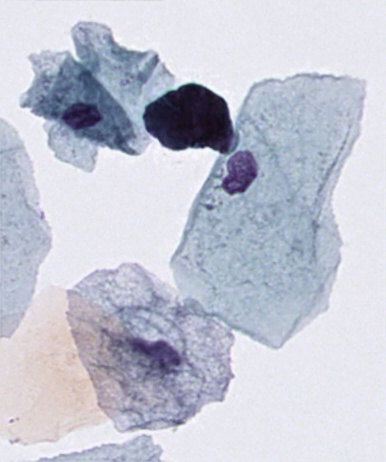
ThinPrep urine specimen, Pap stain; focal planes merged into one sharp picture.
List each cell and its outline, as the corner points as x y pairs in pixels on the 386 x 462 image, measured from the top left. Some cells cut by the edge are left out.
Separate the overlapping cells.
Cells identified: 3 superficial squamous cells.
- [92 19 80 21 72 26 71 47 69 49 53 46 30 54 33 81 20 99 20 109 31 109 34 116 45 121 45 135 53 156 85 173 93 169 93 155 98 146 128 153 139 153 147 147 149 133 141 120 142 113 169 92 173 82 155 50 126 50 113 37 106 23]: superficial squamous epithelial cell
- [367 79 302 73 283 82 261 82 244 96 237 112 237 141 234 147 220 157 208 174 204 189 188 215 182 245 173 259 176 279 186 295 192 313 209 317 224 327 277 351 295 334 309 326 318 315 327 311 343 262 341 249 344 236 337 221 334 205 335 188 343 164 352 152 361 130 369 90]: superficial squamous epithelial cell
- [94 271 67 292 65 322 73 349 89 381 95 401 118 432 172 429 188 422 203 405 217 403 225 398 233 378 231 350 235 335 221 321 207 313 200 302 178 294 171 285 157 279 137 263 124 263 114 269]: superficial squamous epithelial cell